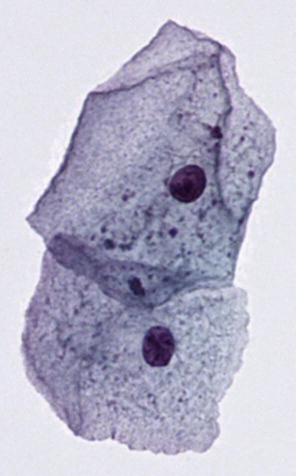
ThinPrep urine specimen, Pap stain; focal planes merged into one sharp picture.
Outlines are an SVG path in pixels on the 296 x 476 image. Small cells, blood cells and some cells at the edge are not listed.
- d="M172 20L162 26L114 78L95 87L87 96L60 169L28 217L29 225L46 240L48 253L52 258L70 270L92 279L111 299L138 308H151L186 290L232 284L240 246L246 233V222L260 192L263 174L274 160L276 136L270 118L240 88L234 54L203 33L184 28Z": superficial squamous cell
- d="M50 239L48 250L42 258L38 285L24 317L22 360L31 384L49 401L54 412L70 426L75 435L86 440H114L132 450L157 452L167 456H175L188 450L207 451L216 442L220 433L218 416L222 396L242 366L250 324L248 294L232 283L192 270H170L130 258L110 256L72 236Z": superficial squamous cell
In this view: 2 superficial squamous cells.